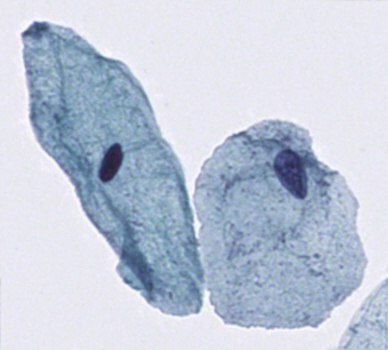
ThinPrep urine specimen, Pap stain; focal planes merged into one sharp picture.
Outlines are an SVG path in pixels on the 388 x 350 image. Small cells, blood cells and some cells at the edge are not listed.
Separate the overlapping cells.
In this view: 2 superficial squamous cells.
Superficial squamous cell at d="M31 24L22 33L30 96L28 115L40 147L64 169L89 219L119 256L120 262L116 269L119 277L149 304L162 312L179 317L197 314L204 301V268L194 231V213L188 195V184L180 161L158 129L142 85L124 63L106 59L72 29L44 21Z"
Superficial squamous cell at d="M267 119L232 135L218 145L204 161L196 177L192 197L200 221V274L210 293L212 307L228 325L264 329L316 327L327 319L334 307L358 288L364 277L366 257L356 229L358 203L343 176L317 159L306 130L294 123Z"